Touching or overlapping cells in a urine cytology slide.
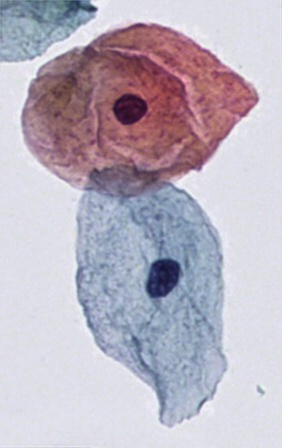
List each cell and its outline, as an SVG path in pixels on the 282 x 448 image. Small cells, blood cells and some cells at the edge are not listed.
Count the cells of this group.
2 superficial squamous cells.
1. Superficial squamous epithelial cell: d="M259 92L211 50L200 46L180 31L148 22L121 26L103 33L86 46L72 48L41 66L29 84L27 99L21 112L23 141L46 169L78 190L115 198H134L164 184L179 181L203 167L241 118L257 106Z"
2. Superficial squamous epithelial cell: d="M120 160L96 169L79 199L75 240L77 300L84 310L87 325L98 347L153 388L159 398V419L163 425L172 428L198 414L203 404L214 394L227 368V358L223 352L221 318L225 288L223 244L218 230L203 208L185 191L162 175Z"